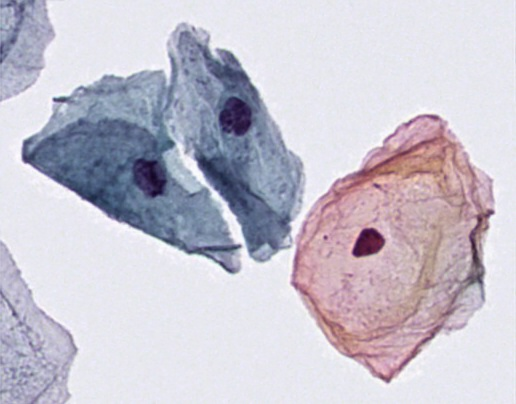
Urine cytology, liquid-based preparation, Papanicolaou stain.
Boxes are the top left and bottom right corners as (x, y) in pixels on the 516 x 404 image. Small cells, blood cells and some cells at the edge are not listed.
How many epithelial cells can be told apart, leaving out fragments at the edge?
Cells identified: 3 superficial squamous cells.
Superficial squamous cells: (158, 22), (306, 262); (20, 70), (242, 273); (290, 114), (494, 382)